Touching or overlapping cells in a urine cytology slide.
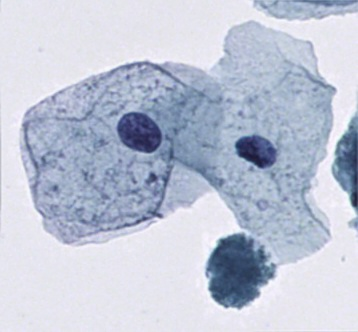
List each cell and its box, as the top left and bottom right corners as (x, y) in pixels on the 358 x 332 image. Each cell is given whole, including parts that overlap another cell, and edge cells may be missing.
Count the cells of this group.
Cells identified: 2 superficial squamous cells.
Superficial squamous cell at (157, 22), (335, 264)
Superficial squamous cell at (19, 60), (223, 246)